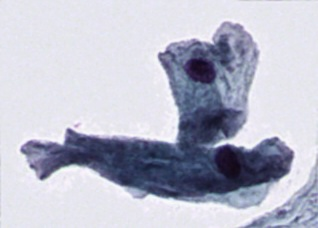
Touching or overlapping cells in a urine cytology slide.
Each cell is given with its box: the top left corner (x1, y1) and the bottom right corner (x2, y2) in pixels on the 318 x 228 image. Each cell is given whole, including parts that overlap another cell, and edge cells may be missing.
Superficial squamous cells: x1=158, y1=21, x2=260, y2=156; x1=20, y1=127, x2=294, y2=209
Cells identified: 2 superficial squamous cells.